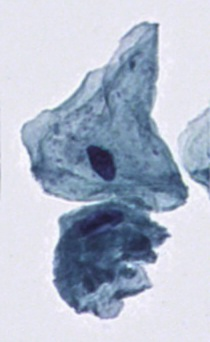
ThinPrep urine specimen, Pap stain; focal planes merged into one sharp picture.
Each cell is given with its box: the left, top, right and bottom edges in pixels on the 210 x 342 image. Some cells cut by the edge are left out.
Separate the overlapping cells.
In this view: 2 superficial squamous cells.
- left=21, top=21, right=189, bottom=213: superficial squamous epithelial cell
- left=53, top=201, right=171, bottom=319: superficial squamous epithelial cell